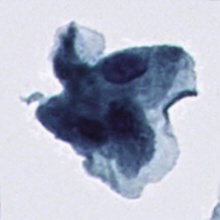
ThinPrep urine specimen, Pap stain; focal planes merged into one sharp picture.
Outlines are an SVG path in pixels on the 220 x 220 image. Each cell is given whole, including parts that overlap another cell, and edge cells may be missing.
- d="M113 97L104 104L97 128L98 144L104 157L122 174L135 178L149 165L151 119L146 109L136 101Z": superficial squamous epithelial cell
- d="M180 47L132 49L102 59L49 97L40 121L60 141L80 151L84 157L83 169L87 174L109 184L117 194L132 202L141 200V194L146 188L157 185L171 175L181 161L182 147L169 111L177 103L196 99L198 89L195 61Z": superficial squamous epithelial cell
2 superficial squamous cells.